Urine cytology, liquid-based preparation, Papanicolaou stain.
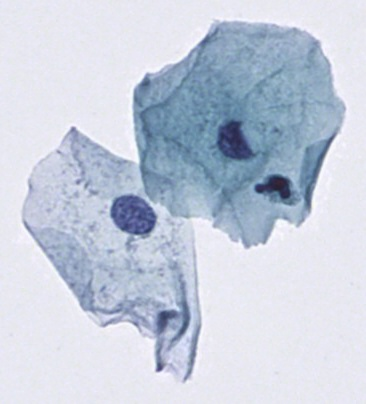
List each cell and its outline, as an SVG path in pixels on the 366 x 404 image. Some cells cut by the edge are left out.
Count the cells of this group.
In this view: 2 superficial squamous cells.
Superficial squamous epithelial cell at d="M216 22L187 58L149 73L133 93V125L139 153V169L149 199L179 218H207L243 247L253 248L267 242L277 218H284L299 225L309 216L311 192L327 149L343 124L345 104L336 94L331 64L322 51L321 44L311 34L297 28L263 22Z"
Superficial squamous epithelial cell at d="M71 128L60 146L32 170L21 218L34 240L52 261L59 276L72 289L82 309L95 324H133L139 332L155 342L156 370L169 374L180 382H187L195 366L201 330L195 230L191 218L178 206L175 191L165 176L107 152L83 136L77 128Z"